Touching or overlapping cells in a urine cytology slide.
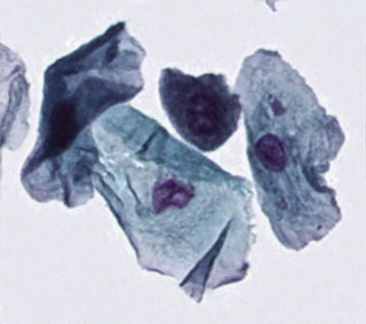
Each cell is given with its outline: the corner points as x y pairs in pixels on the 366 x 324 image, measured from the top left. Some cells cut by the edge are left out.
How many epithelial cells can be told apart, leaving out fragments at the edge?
Cells identified: 4 superficial squamous cells.
1. Superficial squamous epithelial cell: [165 68 159 76 159 97 173 128 182 138 204 152 217 149 233 134 243 114 243 107 230 89 227 78 222 74 191 76 177 68]
2. Superficial squamous epithelial cell: [121 22 71 55 57 60 45 72 45 94 37 142 21 168 23 188 38 202 61 200 65 206 76 208 95 193 93 179 101 162 101 151 91 138 89 128 108 109 127 103 144 86 141 63 145 52]
3. Superficial squamous epithelial cell: [256 50 245 58 233 91 233 98 243 116 247 159 257 188 257 200 262 212 269 219 277 240 291 250 303 250 307 244 325 237 341 218 335 188 329 184 327 175 332 162 345 144 345 134 336 119 319 104 315 92 279 53 266 49]
4. Superficial squamous epithelial cell: [107 90 101 97 86 130 84 152 92 164 92 184 124 231 139 265 146 270 174 279 188 297 197 303 201 303 203 295 211 290 241 281 248 270 252 241 255 238 253 184 243 175 231 176 208 156 176 139 157 120 138 112 120 92 114 89]